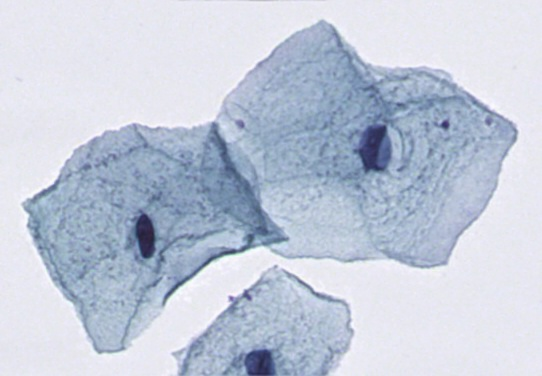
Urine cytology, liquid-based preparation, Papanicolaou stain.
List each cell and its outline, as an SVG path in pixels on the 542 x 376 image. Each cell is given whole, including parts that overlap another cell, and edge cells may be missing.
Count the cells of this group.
In this view: 3 superficial squamous cells.
1. Superficial squamous epithelial cell: d="M288 37L243 78L221 106L215 125L221 144V156L218 166L205 178L212 198L227 212L249 222L258 234L259 242L282 258H332L341 262L389 258L414 268H436L447 264L462 231L481 214L497 185L501 162L517 138V128L507 118L489 110L483 102L461 89L446 72L432 68H381L365 64L328 22H317Z"
2. Superficial squamous epithelial cell: d="M215 122L192 128H149L141 124H129L117 130L103 132L72 153L54 185L23 202V209L29 216L27 230L55 285L75 306L98 353L116 354L124 351L159 315L171 294L209 262L257 246L274 248L282 242L283 234L259 204L252 167L244 154L228 143Z"
3. Superficial squamous epithelial cell: d="M351 310L348 303L340 298L323 294L289 271L275 266L265 272L249 290L234 299L204 333L177 354V366L181 373L190 375H329L337 370L352 346Z"